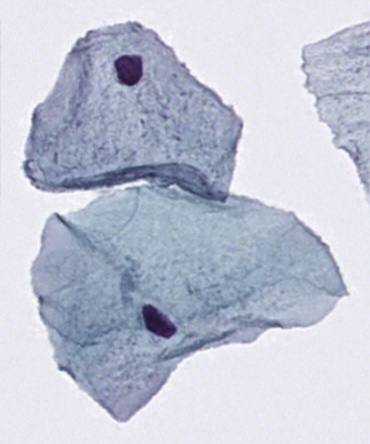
Touching or overlapping cells in a urine cytology slide.
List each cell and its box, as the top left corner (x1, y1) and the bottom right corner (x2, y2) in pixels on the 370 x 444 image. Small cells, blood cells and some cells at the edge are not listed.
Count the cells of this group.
In this view: 2 superficial squamous cells.
Superficial squamous epithelial cell at x1=23, y1=22, x2=243, y2=204
Superficial squamous epithelial cell at x1=31, y1=186, x2=347, y2=422